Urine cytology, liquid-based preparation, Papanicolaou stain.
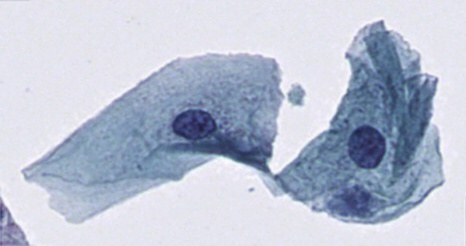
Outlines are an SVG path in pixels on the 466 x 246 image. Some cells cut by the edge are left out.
- d="M381 21L365 25L349 46L346 57L351 64V79L328 130L319 133L305 145L275 179V185L282 194L317 213H327L345 223L378 225L395 220L418 207L445 182L441 135L431 121L437 79L420 71L419 57L399 33L386 28Z": superficial squamous epithelial cell
- d="M279 63L270 57L249 53H207L197 57H181L111 103L105 111L79 127L73 135L24 170L23 176L27 181L45 188L49 193V205L71 223H83L107 207L130 199L141 191L178 181L213 157H229L237 163L257 169L265 181L269 180V162L277 138V117L283 105Z": superficial squamous epithelial cell
2 superficial squamous cells.